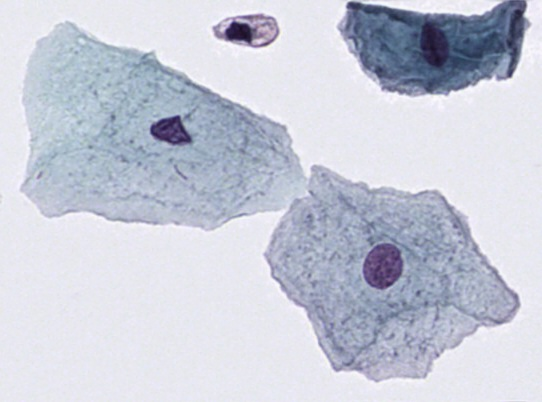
Touching or overlapping cells in a urine cytology slide.
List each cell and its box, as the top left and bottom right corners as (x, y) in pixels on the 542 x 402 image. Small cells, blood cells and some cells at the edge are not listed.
Superficial squamous cell at (337, 1), (531, 97)
Superficial squamous cell at (21, 23), (307, 229)
Superficial squamous cell at (265, 165), (521, 381)
In this view: 3 superficial squamous cells.